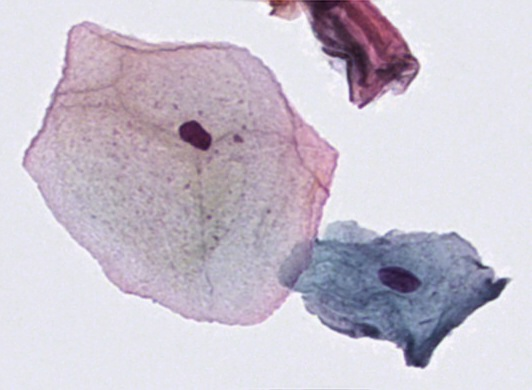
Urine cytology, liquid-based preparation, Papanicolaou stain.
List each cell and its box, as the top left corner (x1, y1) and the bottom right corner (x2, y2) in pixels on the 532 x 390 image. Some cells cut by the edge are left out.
- x1=22, y1=21, x2=338, y2=325: superficial squamous epithelial cell
- x1=280, y1=221, x2=506, y2=369: superficial squamous epithelial cell
Cells identified: 2 superficial squamous cells.